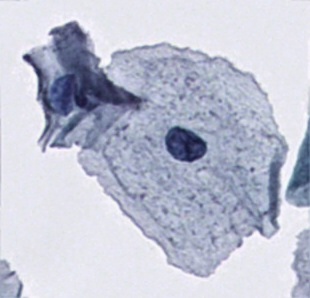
Papanicolaou-stained urine cytology from a healthy person.
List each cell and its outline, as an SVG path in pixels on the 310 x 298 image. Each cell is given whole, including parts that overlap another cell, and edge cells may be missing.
Superficial squamous epithelial cell at d="M75 21L55 27L47 44L35 47L23 55L37 75V98L45 112L46 124L37 143L39 151L94 147L117 121L133 111L139 103L137 95L110 79L103 69L92 40L84 28Z"
Superficial squamous epithelial cell at d="M121 50L111 57L108 70L109 83L105 103L111 111L110 117L100 134L89 145L81 147L79 165L87 174L98 178L103 191L119 205L143 235L160 246L172 266L197 277H209L249 236L257 233L271 239L279 233L277 219L281 210V169L287 161L289 147L277 129L269 98L256 78L236 68L224 57L207 56L200 51L181 49L169 43Z"
In this view: 2 superficial squamous cells.